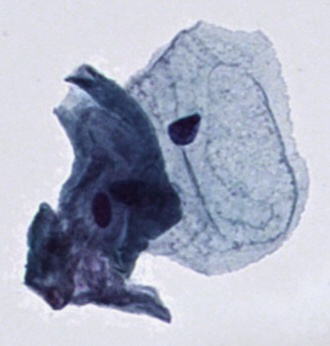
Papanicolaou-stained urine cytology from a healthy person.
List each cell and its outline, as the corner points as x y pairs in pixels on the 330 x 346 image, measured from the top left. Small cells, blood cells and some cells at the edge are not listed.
- [76 68 69 77 70 81 87 91 107 112 111 120 105 135 111 161 107 191 127 215 127 247 135 254 140 255 146 251 151 255 169 257 184 267 205 275 224 275 243 269 271 254 291 237 307 203 309 173 293 141 289 93 283 81 281 66 271 41 257 31 229 31 217 25 199 22 178 33 167 47 151 57 147 67 130 78 123 89 87 65]: superficial squamous epithelial cell
- [82 65 67 76 67 97 55 110 55 116 70 137 75 150 71 177 64 185 59 199 61 224 71 243 69 301 73 305 111 305 112 295 130 285 136 261 145 247 180 220 183 204 168 177 159 140 148 116 115 83 88 65]: superficial squamous epithelial cell
- [44 203 39 207 27 235 29 259 25 283 53 308 63 309 71 294 77 259 77 240 62 218]: superficial squamous epithelial cell
3 superficial squamous cells.